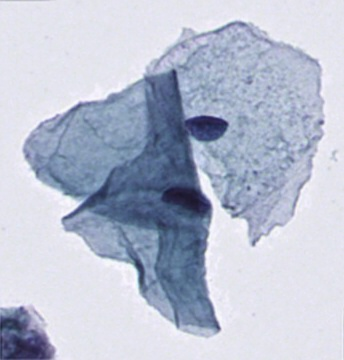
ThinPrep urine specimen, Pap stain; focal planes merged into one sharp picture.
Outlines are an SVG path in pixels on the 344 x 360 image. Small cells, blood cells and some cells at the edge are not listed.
Superficial squamous epithelial cell at d="M186 28L175 45L158 60L150 62L146 68L144 82L148 96L150 153L170 162H191L192 158L196 159L220 206L229 215L246 224L248 241L256 246L268 233L291 220L301 188L308 182L312 172L316 150L324 134V102L320 94L322 68L315 59L300 49L274 41L249 22L235 20L211 32H196Z"
Superficial squamous epithelial cell at d="M174 76L146 75L126 90L110 94L106 100L82 102L68 112L38 124L22 146L24 158L34 170L36 178L56 191L101 208H113L134 198L161 194L174 186H192L197 183L198 172L192 159L190 139L184 127L182 96Z"
Superficial squamous epithelial cell at d="M158 76L150 82L156 98L152 105V139L148 150L131 162L118 166L97 191L62 220V226L69 232L82 236L90 248L103 258L133 263L140 272V293L153 307L181 331L192 336L210 337L220 330L206 284V252L214 208L200 189V177L193 161L192 146L184 129L180 97L174 80L169 75Z"
Cells identified: 3 superficial squamous cells.